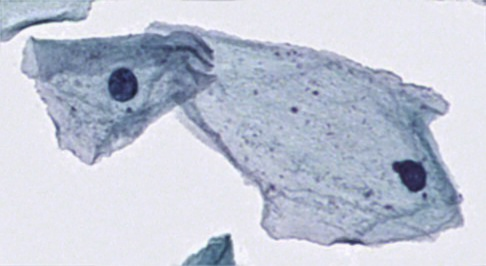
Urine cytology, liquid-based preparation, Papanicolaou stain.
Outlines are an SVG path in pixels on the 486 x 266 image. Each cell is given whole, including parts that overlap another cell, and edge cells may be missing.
- d="M195 33L183 31L173 35L168 32L165 24L151 23L139 35L89 37L75 41L31 39L23 51L21 70L36 82L38 95L55 125L57 145L79 157L83 163L93 165L115 150L134 142L151 123L189 100L208 83L211 77L209 57Z": superficial squamous epithelial cell
- d="M169 27L167 42L181 61L183 69L177 93V115L198 140L230 160L241 171L243 179L261 191V227L273 239H305L321 245L357 243L367 247H380L393 241H435L447 229L463 225L461 195L429 130L430 123L449 110L448 103L440 94L429 87L409 85L397 73L387 69H371L330 51H317L287 43L247 41L219 31H208L189 25Z": superficial squamous epithelial cell
2 superficial squamous cells.